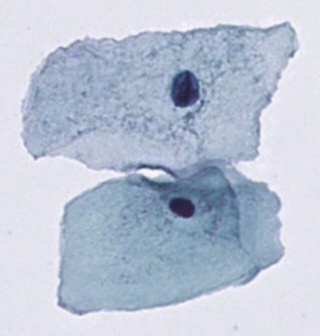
Urine cytology, liquid-based preparation, Papanicolaou stain.
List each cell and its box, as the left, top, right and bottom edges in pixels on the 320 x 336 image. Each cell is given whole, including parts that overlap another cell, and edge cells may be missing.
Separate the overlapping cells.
In this view: 2 superficial squamous cells.
Superficial squamous cell at left=22, top=22, right=298, bottom=180
Superficial squamous cell at left=57, top=160, right=284, bottom=316